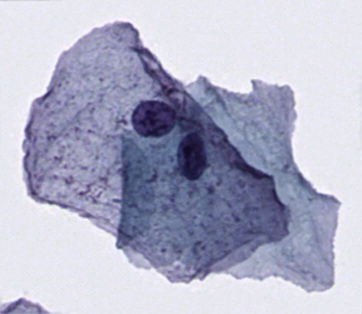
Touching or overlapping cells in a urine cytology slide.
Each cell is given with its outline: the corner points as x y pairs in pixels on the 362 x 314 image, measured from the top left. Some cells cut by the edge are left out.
- [116 21 92 30 68 48 55 66 46 93 31 103 23 140 23 181 33 201 73 211 93 221 98 228 113 234 119 246 129 247 138 242 154 225 166 192 181 184 211 180 228 166 230 155 223 133 214 126 189 91 167 73 155 55 143 46 137 29 125 21]: superficial squamous cell
- [125 141 123 205 117 240 119 247 135 267 156 269 173 283 185 283 213 273 229 273 237 279 277 277 315 293 332 287 335 281 335 233 341 201 333 195 315 191 302 176 293 159 291 139 295 128 295 96 291 88 255 79 249 93 237 93 222 89 205 77 199 77 185 91 186 97 177 118 177 136 169 148 163 146 156 135 147 132 136 133]: superficial squamous cell
In this view: 2 superficial squamous cells.